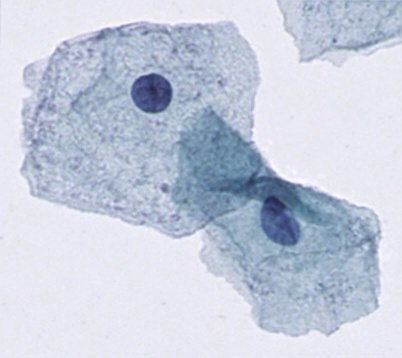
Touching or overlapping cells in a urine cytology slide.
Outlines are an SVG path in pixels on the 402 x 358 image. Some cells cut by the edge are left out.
- d="M237 27L229 21L178 25L133 23L99 29L73 37L58 46L46 62L38 65L30 84L31 93L21 110V144L25 148L21 175L28 182L31 195L75 210L116 217L131 225L155 227L170 237H188L211 220L234 210L241 201L252 195L257 181L271 171L251 140L253 101L261 79L257 57Z": superficial squamous cell
- d="M193 117L179 141V171L173 183V199L181 217L200 227L203 245L199 256L208 270L228 280L250 305L251 315L259 327L267 332L301 337L309 331L331 335L343 323L360 319L373 312L379 303L381 284V227L375 213L367 207L353 205L309 185H298L280 179L264 162L248 136L237 131L215 113H203Z": superficial squamous cell
In this view: 2 superficial squamous cells.